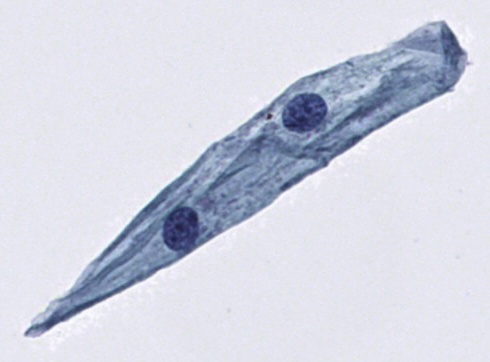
Urine cytology, liquid-based preparation, Papanicolaou stain.
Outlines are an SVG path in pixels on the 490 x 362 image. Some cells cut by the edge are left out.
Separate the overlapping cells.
Cells identified: 2 superficial squamous cells.
Superficial squamous cell at d="M449 25L444 21L425 23L383 51L355 56L319 73L302 77L287 87L273 103L242 127L247 134L246 141L237 150L227 169L199 192L195 203L203 216L210 221L226 223L241 220L270 204L277 195L310 173L323 169L335 157L399 115L451 91L466 69L467 54Z"
Superficial squamous cell at d="M313 152L295 149L260 133L240 131L214 140L191 163L142 201L128 221L112 232L97 253L71 275L35 313L23 332L37 335L36 337L44 335L71 315L138 283L181 258L198 244L251 220L271 203L294 191L306 179L320 172L327 163Z"